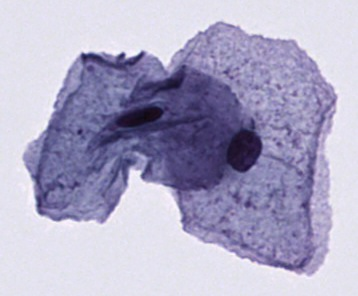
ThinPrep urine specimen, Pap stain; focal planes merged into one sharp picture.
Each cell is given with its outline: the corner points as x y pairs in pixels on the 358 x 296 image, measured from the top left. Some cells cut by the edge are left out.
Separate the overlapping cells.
In this view: 2 superficial squamous cells.
Superficial squamous epithelial cell at [218 22 195 35 169 63 169 78 174 85 174 92 160 126 160 137 166 145 164 180 179 206 182 225 192 236 263 268 294 275 316 275 328 254 333 225 331 172 326 157 326 139 333 129 337 105 335 90 322 77 315 61 297 42 266 39 243 30 241 26 229 26]
Superficial squamous epithelial cell at [23 154 23 162 33 180 35 210 40 216 57 222 105 222 127 188 131 168 138 168 147 179 174 190 209 188 226 176 243 148 249 128 243 109 234 94 211 76 194 70 167 73 160 60 149 52 131 58 123 54 89 52 79 55 71 64 55 98 51 119 45 131 29 142]